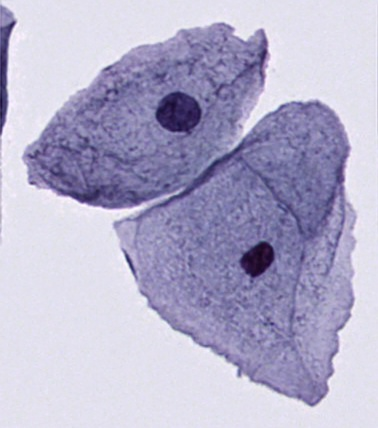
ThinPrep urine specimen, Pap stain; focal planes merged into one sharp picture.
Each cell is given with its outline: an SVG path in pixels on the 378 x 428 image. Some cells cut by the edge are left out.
Superficial squamous cell at d="M266 34L257 32L255 36L243 39L233 32L230 24L217 22L204 28L180 30L167 42L133 48L121 60L102 70L91 86L73 94L59 108L43 134L25 150L23 160L27 168V180L34 186L49 188L59 195L111 210L132 208L195 186L218 162L233 154L243 134V122L257 104L265 86V70L269 60Z"
Superficial squamous cell at d="M283 104L275 112L262 117L237 148L211 164L195 183L174 196L152 203L137 214L118 219L115 222V230L124 256L137 280V287L151 308L164 321L190 335L205 348H211L245 378L283 396L315 406L327 394V384L335 370L333 361L339 349V332L351 316L353 308L351 254L355 246L353 226L357 215L345 193V162L351 149L345 128L330 107L319 100Z"
2 superficial squamous cells.